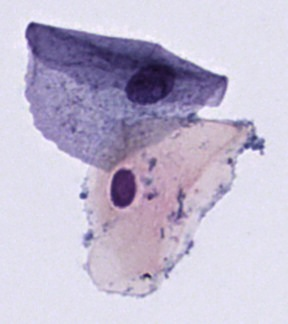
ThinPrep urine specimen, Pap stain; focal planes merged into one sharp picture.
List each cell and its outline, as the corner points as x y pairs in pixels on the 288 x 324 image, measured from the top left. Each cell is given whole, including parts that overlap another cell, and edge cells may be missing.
- [26 29 30 60 26 69 24 94 32 110 34 124 62 151 92 166 112 168 128 154 155 144 192 121 203 108 218 106 228 88 228 81 224 76 183 60 153 42 110 38 36 22 28 24]: superficial squamous cell
- [252 122 198 116 174 118 140 112 118 120 104 130 86 158 90 170 81 182 78 192 88 218 88 230 84 234 88 256 84 267 86 274 99 290 106 294 145 298 164 282 165 277 189 252 194 243 196 228 203 217 233 184 236 158 246 148 264 150 264 144]: superficial squamous cell
In this view: 2 superficial squamous cells.